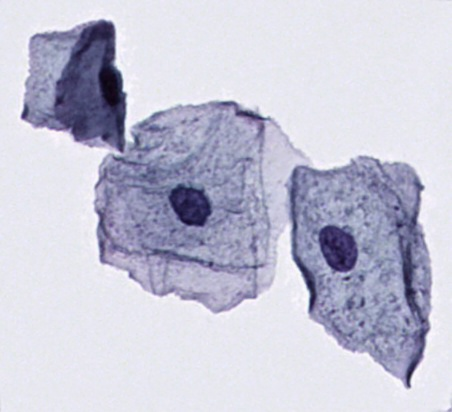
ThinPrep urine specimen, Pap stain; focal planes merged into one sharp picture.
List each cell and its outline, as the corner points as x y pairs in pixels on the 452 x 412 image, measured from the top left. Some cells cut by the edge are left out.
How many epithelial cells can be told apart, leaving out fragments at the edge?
3 superficial squamous cells.
- [34 34 28 42 28 78 22 110 25 123 45 130 66 131 84 146 122 151 126 144 126 91 124 78 116 67 116 26 108 20 91 20 67 30 45 30]: superficial squamous epithelial cell
- [162 110 136 124 123 149 102 160 98 182 94 187 94 212 99 218 97 235 102 264 126 270 151 294 174 294 184 300 198 300 214 312 228 312 243 301 255 298 271 284 276 270 276 244 292 216 292 181 297 171 306 166 306 157 292 145 279 123 236 102 216 100]: superficial squamous epithelial cell
- [300 164 291 173 288 181 290 256 308 286 308 314 349 352 366 352 408 386 424 357 432 310 432 264 424 231 418 223 422 196 420 178 414 168 406 162 380 162 372 156 360 156 338 168 326 170]: superficial squamous epithelial cell